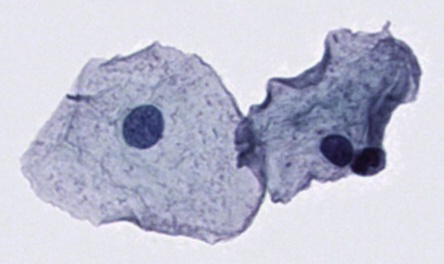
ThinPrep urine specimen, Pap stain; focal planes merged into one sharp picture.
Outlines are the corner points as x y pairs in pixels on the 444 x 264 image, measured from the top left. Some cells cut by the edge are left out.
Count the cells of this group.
Cells identified: 2 superficial squamous cells.
1. Superficial squamous cell: [409 45 395 39 386 30 352 32 347 28 336 28 327 33 324 40 324 55 319 63 299 76 276 76 268 81 268 94 265 100 249 111 237 129 236 144 243 164 264 184 267 195 274 204 290 202 296 194 314 182 338 182 350 174 360 174 359 156 364 152 382 149 382 139 390 116 398 106 408 104 418 95 422 68]
2. Superficial squamous cell: [89 61 75 80 71 93 65 95 22 156 22 173 36 194 75 218 97 225 132 222 146 232 188 236 208 244 217 244 242 234 252 224 266 198 270 166 258 128 250 118 242 116 233 94 216 70 194 54 186 54 156 42 129 56 114 56 108 60 94 58]